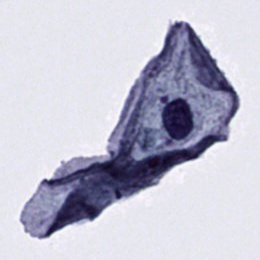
Touching or overlapping cells in a urine cytology slide.
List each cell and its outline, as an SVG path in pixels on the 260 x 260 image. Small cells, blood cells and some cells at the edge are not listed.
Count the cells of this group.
2 superficial squamous cells.
- d="M186 22H175L169 27L164 47L147 64L131 88L120 122L108 139V156L104 161L108 172L135 191L154 185L177 165L198 158L217 142H224L230 135L228 126L240 104L238 94L200 42L192 26Z": superficial squamous cell
- d="M161 176L119 150L100 155L72 156L49 180H42L36 186L20 215L22 227L37 241L45 239L57 230L67 229L76 222L96 221L109 205L156 188Z": superficial squamous cell